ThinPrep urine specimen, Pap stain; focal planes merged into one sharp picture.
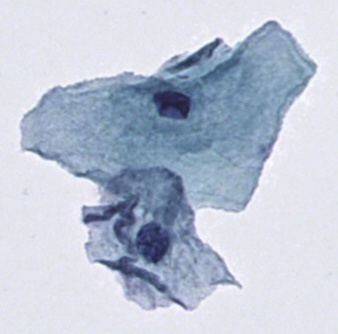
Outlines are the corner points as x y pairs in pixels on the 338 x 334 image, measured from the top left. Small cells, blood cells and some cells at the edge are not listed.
1. Superficial squamous cell: [317 65 300 48 294 36 278 22 269 21 237 46 231 47 219 39 209 43 201 51 174 57 153 77 120 73 115 77 91 79 51 89 22 119 21 145 30 153 54 161 77 177 93 180 103 188 106 198 110 201 139 201 163 215 171 215 187 205 197 209 214 207 238 213 245 209 253 197 263 165 279 137 284 115 291 103 304 91 317 71]
2. Superficial squamous cell: [115 175 104 184 102 201 82 208 81 221 87 225 89 231 85 243 86 256 116 273 121 289 130 301 147 310 178 305 186 311 193 311 217 287 237 284 223 257 196 233 195 211 185 201 181 179 171 169 134 169]
2 superficial squamous cells.